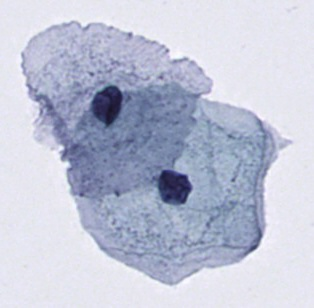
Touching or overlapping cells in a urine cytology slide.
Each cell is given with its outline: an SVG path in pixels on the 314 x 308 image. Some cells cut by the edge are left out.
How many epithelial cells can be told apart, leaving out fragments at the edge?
In this view: 2 superficial squamous cells.
1. Superficial squamous epithelial cell: d="M33 36L24 48L21 58L27 93L39 106L33 136L41 146L56 148L63 154V160L69 168V184L74 193L100 196L143 187L175 162L191 132L198 100L213 89L208 75L195 62L185 58L174 60L169 56V50L164 44L98 22L87 26L65 22Z"
2. Superficial squamous epithelial cell: d="M151 86L131 92L86 123L78 138L67 148V177L83 228L90 233L99 248L119 262L163 284L174 286L205 268H221L241 262L260 245L265 232V175L281 149L288 144V139L245 108L199 98L177 86Z"